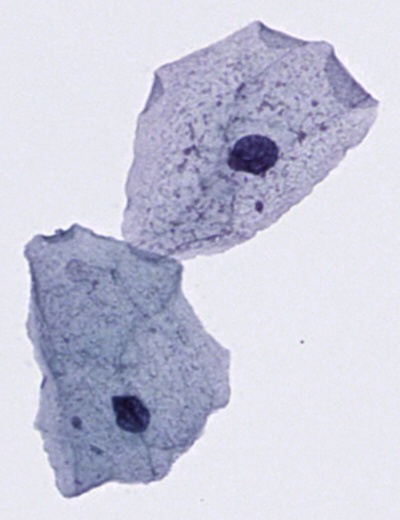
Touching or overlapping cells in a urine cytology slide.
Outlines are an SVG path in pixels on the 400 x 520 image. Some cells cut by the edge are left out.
1. Superficial squamous cell: d="M328 43L300 40L270 29L260 22H253L220 42L197 50L182 60L165 64L154 72L152 92L138 116L134 136V160L126 180V208L122 220L124 240L135 251L150 258L187 260L196 256L222 253L232 246L242 244L300 202L350 148L361 142L378 114V104L356 82Z"
2. Superficial squamous cell: d="M81 224H75L51 236H36L26 244L24 251L32 274L26 330L34 345V356L44 374L40 408L34 426L42 437L56 485L67 498H75L108 482L148 484L166 478L172 464L204 432L209 416L230 402V354L209 335L186 300L182 290L180 260L150 254L121 240L96 234Z"
In this view: 2 superficial squamous cells.